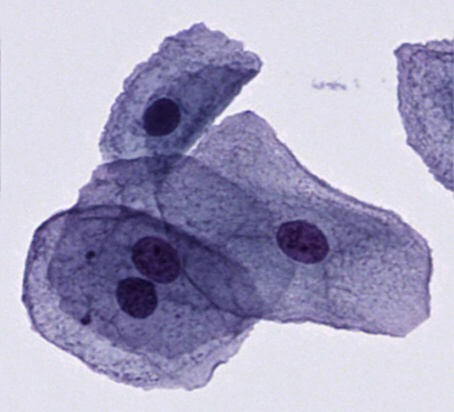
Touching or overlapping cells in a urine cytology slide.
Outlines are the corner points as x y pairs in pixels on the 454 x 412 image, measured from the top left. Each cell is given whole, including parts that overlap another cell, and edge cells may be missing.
Superficial squamous cell at [260 57 253 52 247 52 241 43 205 24 195 24 166 38 154 55 133 68 124 82 122 92 112 104 99 139 99 150 105 164 95 174 103 173 118 182 141 182 149 186 159 184 241 88 257 76 261 69]
Superficial squamous cell at [152 160 157 169 154 188 162 235 175 251 185 276 194 289 215 307 273 322 316 322 341 330 358 330 396 338 404 337 428 318 431 312 429 282 433 273 431 250 425 240 393 211 352 198 311 174 277 138 275 130 255 113 237 112 227 116 205 132 189 155]
Superficial squamous cell at [195 156 157 156 127 164 106 165 90 177 81 191 60 247 50 262 49 283 61 294 62 312 76 320 90 334 127 350 161 357 181 355 220 332 255 322 275 306 294 285 297 277 296 254 278 214 265 198 239 182 213 172 206 166 206 162]
Superficial squamous cell at [34 232 29 246 21 292 31 328 50 343 77 357 93 372 113 382 134 386 139 390 198 390 210 381 218 366 233 356 263 315 265 300 248 267 221 245 174 226 154 212 132 208 114 198 81 198 73 208 53 214]
In this view: 4 superficial squamous cells.